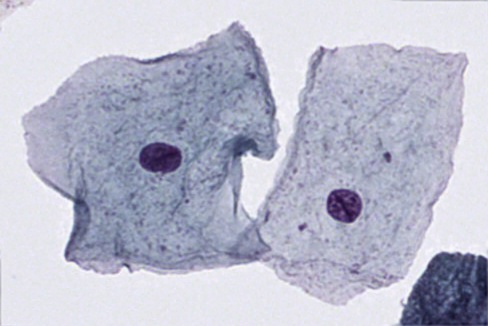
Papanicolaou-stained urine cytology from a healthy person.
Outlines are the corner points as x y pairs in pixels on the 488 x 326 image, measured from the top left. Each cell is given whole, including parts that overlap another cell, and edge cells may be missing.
1. Superficial squamous epithelial cell: [462 53 440 53 427 47 395 49 385 43 338 49 320 47 314 51 308 61 306 84 298 95 294 133 288 141 276 179 258 210 252 229 257 259 267 264 278 279 321 301 342 307 362 291 388 287 405 278 432 222 434 205 452 177 454 151 464 119 464 71 468 59]
2. Superficial squamous epithelial cell: [240 23 232 24 194 47 164 57 134 59 109 55 92 60 80 67 53 98 24 115 22 129 28 164 45 185 76 205 74 229 64 253 68 262 76 263 86 271 107 275 122 269 148 269 166 275 185 275 204 269 219 269 268 259 270 249 240 200 244 185 242 159 248 153 258 159 272 158 278 149 276 139 280 128 265 61 257 43]
3. Superficial squamous epithelial cell: [401 315 401 322 406 325 488 323 486 257 465 253 438 253 426 265 426 271 413 285]
In this view: 3 superficial squamous cells.